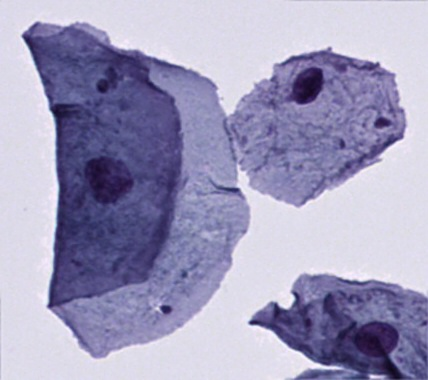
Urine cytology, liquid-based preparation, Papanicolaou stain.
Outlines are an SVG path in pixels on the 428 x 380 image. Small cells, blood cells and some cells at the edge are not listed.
- d="M391 71L370 60L342 56L328 49L292 56L277 63L271 75L257 83L251 93L239 101L226 124L237 166L248 178L250 186L290 206H302L378 161L385 149L400 139L406 129V115L400 105L396 78Z": superficial squamous cell
- d="M39 24L26 34V40L34 55L56 121L58 176L54 274L48 291V308L69 325L83 349L96 358H104L121 347L146 344L174 332L208 302L232 266V250L247 231L250 224V208L244 194L237 187L238 169L226 130V115L220 106L216 85L212 80L196 70L152 58L137 50H120L108 41L103 32L88 24L77 23L66 28L53 24Z": superficial squamous cell
2 superficial squamous cells.